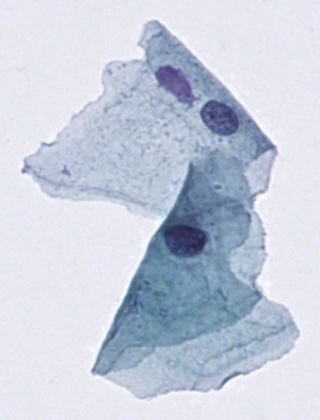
Urine cytology, liquid-based preparation, Papanicolaou stain.
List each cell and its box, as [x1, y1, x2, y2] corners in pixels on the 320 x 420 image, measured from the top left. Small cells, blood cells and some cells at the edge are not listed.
1. Superficial squamous epithelial cell: [22, 20, 277, 240]
2. Superficial squamous epithelial cell: [93, 151, 299, 404]
Cells identified: 2 superficial squamous cells.